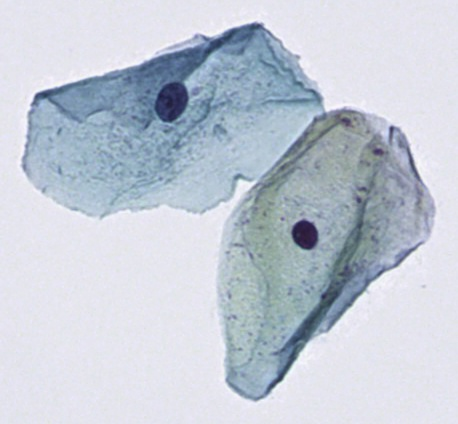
Papanicolaou-stained urine cytology from a healthy person.
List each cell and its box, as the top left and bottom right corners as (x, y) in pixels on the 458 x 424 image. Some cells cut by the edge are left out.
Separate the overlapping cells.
2 superficial squamous cells.
Superficial squamous cells: (21, 24), (324, 216); (217, 108), (435, 400)